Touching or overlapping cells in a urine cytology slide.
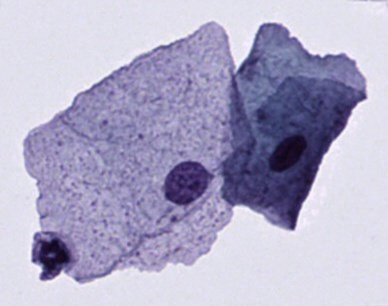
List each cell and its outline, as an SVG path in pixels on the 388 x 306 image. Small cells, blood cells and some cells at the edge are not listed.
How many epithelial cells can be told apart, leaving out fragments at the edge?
2 superficial squamous cells.
1. Superficial squamous cell: d="M266 23L259 27L254 46L236 77L230 101L234 153L224 167L222 191L232 205H244L260 213L274 226L294 231L326 151L348 125L353 109L366 97V81L348 55H310L283 25Z"
2. Superficial squamous cell: d="M220 23L211 21L184 39L142 53L127 66L82 92L66 111L48 123L32 129L24 143V165L29 174L38 181L36 207L42 231L62 243L64 269L76 282L90 283L116 269H138L154 273L172 263L192 265L211 248L218 231L231 219L232 205L242 196L246 179L256 159L258 145L251 115L239 92L228 35Z"